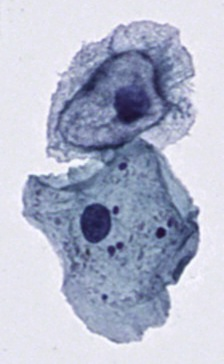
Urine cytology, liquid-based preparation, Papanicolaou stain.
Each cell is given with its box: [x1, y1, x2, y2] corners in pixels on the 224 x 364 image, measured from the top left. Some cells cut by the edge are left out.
- [46, 20, 196, 162]: superficial squamous epithelial cell
- [22, 138, 200, 344]: superficial squamous epithelial cell
In this view: 2 superficial squamous cells.